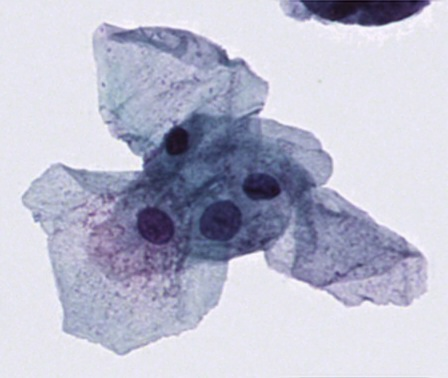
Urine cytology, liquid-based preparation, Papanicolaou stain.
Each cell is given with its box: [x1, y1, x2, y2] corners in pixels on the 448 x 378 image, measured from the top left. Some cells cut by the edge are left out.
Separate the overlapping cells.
In this view: 4 superficial squamous cells.
Superficial squamous cells: [92, 23, 268, 182]; [172, 117, 332, 261]; [264, 187, 428, 307]; [22, 163, 228, 355]